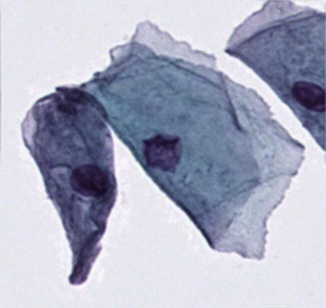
Urine cytology, liquid-based preparation, Papanicolaou stain.
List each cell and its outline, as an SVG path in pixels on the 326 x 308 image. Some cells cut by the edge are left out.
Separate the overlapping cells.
Cells identified: 3 superficial squamous cells.
- d="M268 2L231 34L225 50L268 84L312 137L323 144L325 14L317 8H296L289 2Z": superficial squamous epithelial cell
- d="M137 20L131 42L126 45H115L109 50L111 67L104 72L94 70L90 80L79 86L75 93L89 102L158 187L200 229L210 247L217 251L235 252L243 257L264 258L267 220L272 211L291 193L292 183L303 161V142L271 115L267 103L258 93L215 71V58L211 54L194 51L187 43L175 41L148 22Z": superficial squamous epithelial cell
- d="M64 86L39 98L25 114L21 124V138L41 170L45 192L57 208L65 226L73 255L69 280L72 285L79 286L86 281L99 256L107 218L117 198V178L107 112L87 87Z": superficial squamous epithelial cell